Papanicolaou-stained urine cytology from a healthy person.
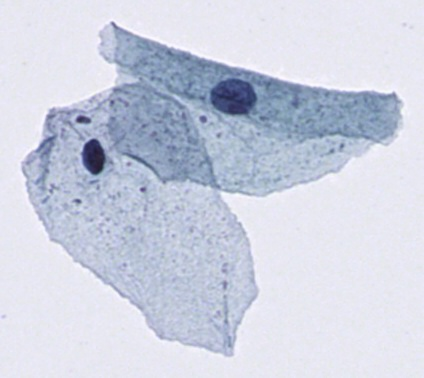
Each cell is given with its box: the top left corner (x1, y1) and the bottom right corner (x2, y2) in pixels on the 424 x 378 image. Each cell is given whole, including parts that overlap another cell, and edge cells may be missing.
Superficial squamous cells: x1=98, y1=23, x2=402, y2=197; x1=22, y1=81, x2=258, y2=357
2 superficial squamous cells.